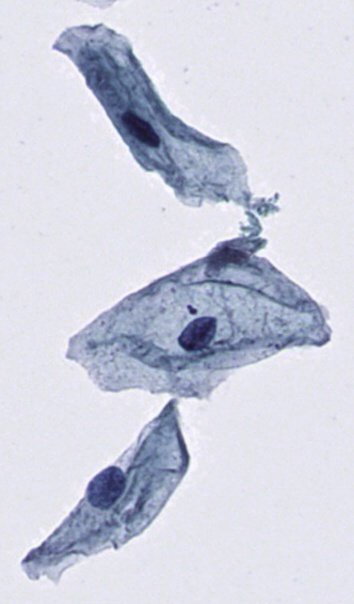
Urine cytology, liquid-based preparation, Papanicolaou stain.
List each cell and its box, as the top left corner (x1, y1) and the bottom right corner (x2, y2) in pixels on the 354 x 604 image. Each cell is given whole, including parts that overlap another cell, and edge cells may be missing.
- x1=53, y1=24, x2=253, y2=208: superficial squamous epithelial cell
- x1=65, y1=236, x2=331, y2=400: superficial squamous epithelial cell
- x1=23, y1=402, x2=191, y2=580: superficial squamous epithelial cell
In this view: 3 superficial squamous cells.